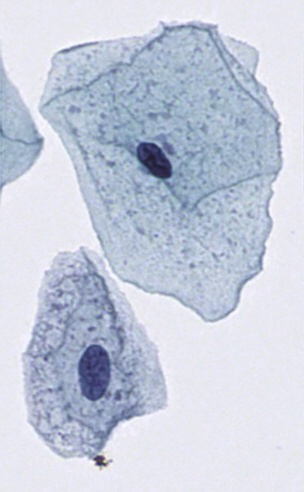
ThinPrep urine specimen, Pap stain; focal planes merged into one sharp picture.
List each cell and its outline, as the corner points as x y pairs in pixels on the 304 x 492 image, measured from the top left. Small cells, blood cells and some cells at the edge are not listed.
1. Superficial squamous cell: [62 49 52 57 50 74 38 107 72 158 80 191 111 268 120 280 152 294 171 296 208 322 217 322 226 317 239 303 243 285 262 268 266 240 274 225 268 204 274 192 274 180 282 167 280 119 270 94 254 77 254 70 258 66 258 50 236 39 224 38 214 24 198 20 168 22 158 26 148 36 92 42]
2. Superficial squamous cell: [88 248 60 252 43 276 38 292 38 311 32 339 22 358 24 394 30 425 48 448 64 458 98 457 120 422 164 410 168 404 168 392 154 342 136 320 128 298 111 278 103 258 98 252]
Cells identified: 2 superficial squamous cells.